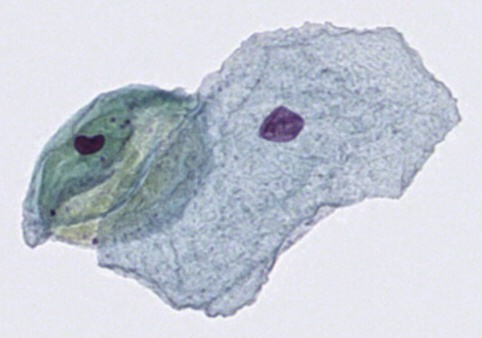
Papanicolaou-stained urine cytology from a healthy person.
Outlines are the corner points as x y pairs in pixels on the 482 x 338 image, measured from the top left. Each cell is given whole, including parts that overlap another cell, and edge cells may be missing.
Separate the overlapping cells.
Cells identified: 2 superficial squamous cells.
1. Superficial squamous cell: [453 95 426 70 419 53 408 46 405 37 391 27 347 29 329 23 307 23 291 29 276 29 252 35 223 63 222 68 202 81 178 124 152 149 136 181 101 218 97 226 97 262 108 271 145 285 175 309 196 309 211 317 230 317 256 302 276 260 314 224 333 210 345 205 354 205 369 197 399 199 431 157 437 143 460 121 461 115]
2. Superficial squamous cell: [201 99 180 87 161 89 142 83 101 93 61 127 40 155 23 204 21 231 24 241 31 247 41 245 49 239 81 247 110 247 161 233 177 223 215 167 209 111]